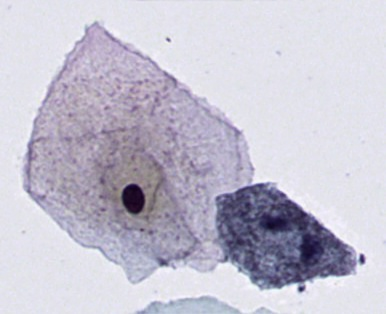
Urine cytology, liquid-based preparation, Papanicolaou stain.
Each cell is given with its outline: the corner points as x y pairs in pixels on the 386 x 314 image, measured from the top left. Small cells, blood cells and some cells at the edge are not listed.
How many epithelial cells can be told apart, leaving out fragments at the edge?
In this view: 2 superficial squamous cells.
1. Superficial squamous epithelial cell: [93 23 81 41 72 48 59 73 53 77 33 123 33 133 21 171 23 189 75 241 84 247 99 249 106 258 121 266 133 283 145 281 159 267 191 267 199 272 211 272 231 255 243 208 241 193 253 180 253 165 249 159 247 140 225 117 224 112 164 72 145 53 129 43 123 43 100 23]
2. Superficial squamous epithelial cell: [219 200 217 233 225 255 260 289 278 289 288 285 304 285 325 277 353 274 361 263 361 257 356 250 335 237 275 184 250 185]